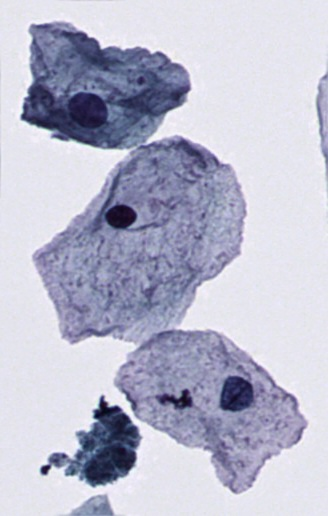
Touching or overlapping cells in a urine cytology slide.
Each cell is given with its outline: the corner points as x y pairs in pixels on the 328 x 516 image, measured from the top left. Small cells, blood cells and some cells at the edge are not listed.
1. Superficial squamous cell: [30 28 30 72 34 76 34 82 22 105 22 120 45 128 62 140 105 150 131 150 148 142 166 114 182 106 190 89 187 72 162 53 153 54 145 48 102 48 96 40 68 22 34 24]
2. Superficial squamous cell: [232 167 217 161 204 146 198 146 180 136 168 136 138 146 114 166 104 188 95 195 84 212 72 219 64 232 55 235 32 255 32 262 54 303 60 334 66 342 78 342 90 336 112 336 143 346 161 333 179 326 200 282 220 273 242 251 246 202]
3. Superficial squamous cell: [164 330 131 353 116 372 115 386 129 400 132 412 138 420 167 433 182 445 208 451 212 456 213 468 219 480 233 493 242 494 253 484 266 461 301 440 308 422 300 413 296 396 275 383 263 367 220 332 179 328]
In this view: 3 superficial squamous cells.